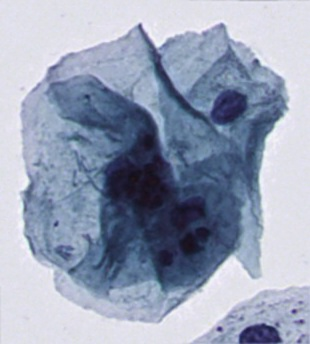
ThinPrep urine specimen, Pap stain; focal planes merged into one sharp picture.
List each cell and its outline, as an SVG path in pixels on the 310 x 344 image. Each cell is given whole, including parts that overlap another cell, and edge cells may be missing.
- d="M171 33L156 41L151 54L158 91L160 124L174 183L213 242L244 264L259 279L262 276L263 217L257 165L268 134L293 104L290 83L276 65L247 50L220 22Z": superficial squamous epithelial cell
- d="M141 26H135L117 41L85 52L67 54L48 70L41 84L25 99L21 107L23 158L29 176V186L21 192L23 232L34 258L40 263L96 286H110L126 274L150 270L151 255L145 239L144 217L168 204L175 196V172L172 163L163 156L159 129L153 116V110L161 108L167 82L155 46Z": superficial squamous epithelial cell
In this view: 2 superficial squamous cells.